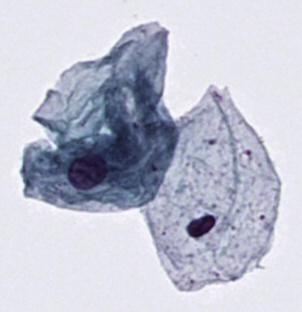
Papanicolaou-stained urine cytology from a healthy person.
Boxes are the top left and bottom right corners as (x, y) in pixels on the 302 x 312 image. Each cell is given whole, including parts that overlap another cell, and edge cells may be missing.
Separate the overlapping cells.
2 superficial squamous cells.
Superficial squamous cell at (22, 21), (178, 212)
Superficial squamous cell at (139, 86), (281, 292)